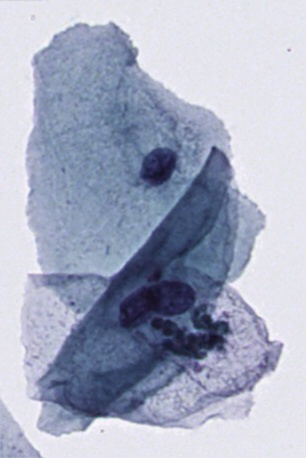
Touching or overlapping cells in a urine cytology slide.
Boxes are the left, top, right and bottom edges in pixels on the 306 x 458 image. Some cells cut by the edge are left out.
Superficial squamous cells: left=25, top=23, right=266, bottom=359; left=36, top=146, right=240, bottom=437; left=20, top=266, right=285, bottom=431
Cells identified: 3 superficial squamous cells.